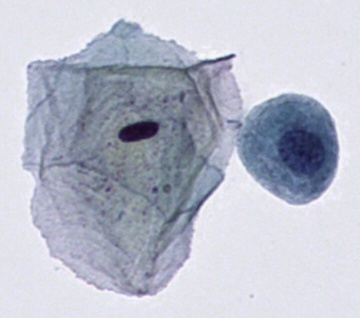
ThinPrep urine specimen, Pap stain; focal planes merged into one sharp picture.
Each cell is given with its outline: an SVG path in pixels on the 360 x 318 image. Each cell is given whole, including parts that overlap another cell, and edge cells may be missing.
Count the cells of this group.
In this view: 2 superficial squamous cells.
1. Superficial squamous cell: d="M282 93L249 111L236 149L243 165L264 189L286 203L307 205L324 193L338 171V134L332 115L316 100L299 93Z"
2. Superficial squamous cell: d="M120 21L108 33L97 36L82 53L61 61H34L29 65L28 116L22 163L24 168L38 179L32 199V221L47 242L50 253L67 264L81 279L98 289L132 297H149L163 290L190 254L194 221L204 201L213 194L226 174L244 127V105L234 77L232 57L200 61L177 43L146 34L131 21Z"